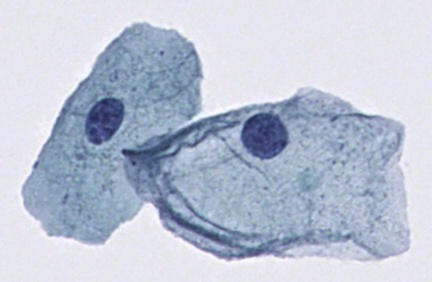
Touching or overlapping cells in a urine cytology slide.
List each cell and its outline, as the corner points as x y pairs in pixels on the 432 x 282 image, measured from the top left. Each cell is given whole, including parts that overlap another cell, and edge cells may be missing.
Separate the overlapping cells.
Cells identified: 2 superficial squamous cells.
- [174 29 134 23 123 30 100 53 90 75 64 103 54 130 22 187 25 208 50 236 68 237 87 245 102 245 117 227 134 218 152 198 163 161 182 143 184 134 202 108 202 65 194 46]: superficial squamous cell
- [410 249 406 194 400 169 404 127 392 119 366 115 344 100 315 88 302 87 290 99 280 103 248 105 202 118 175 133 158 137 133 149 124 157 124 174 134 193 141 201 157 207 163 228 222 261 238 261 252 257 325 257 340 261 378 261 402 255]: superficial squamous cell